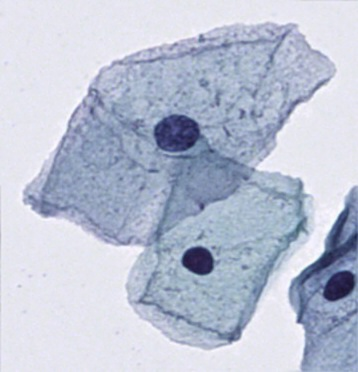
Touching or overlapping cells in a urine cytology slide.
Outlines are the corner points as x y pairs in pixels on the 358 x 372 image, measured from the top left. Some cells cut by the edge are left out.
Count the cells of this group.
Cells identified: 2 superficial squamous cells.
- [335 66 329 58 307 44 295 25 271 22 253 26 221 26 201 36 139 50 105 66 94 78 82 102 70 117 64 138 38 177 24 190 23 200 37 214 75 222 85 232 108 244 148 246 156 237 194 215 205 205 233 194 254 166 274 150 279 130 289 120 294 107 308 101 323 84 328 83 335 76]: superficial squamous cell
- [189 131 180 140 180 157 173 179 155 208 142 253 128 274 126 293 146 323 169 340 182 346 217 350 240 337 253 318 270 281 310 237 314 228 315 201 306 192 304 180 296 182 286 175 265 170 254 171 244 164 227 161 212 153 200 132]: superficial squamous cell